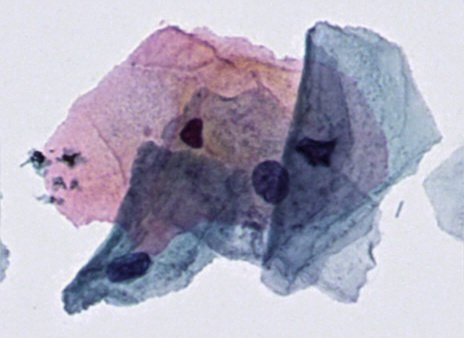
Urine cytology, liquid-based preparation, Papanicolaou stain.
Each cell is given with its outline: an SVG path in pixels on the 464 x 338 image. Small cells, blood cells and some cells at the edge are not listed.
Superficial squamous epithelial cell at d="M43 181L48 200L78 229H83L92 222L122 226L130 233L131 248L135 257L141 259L151 258L164 251L178 234L194 229L201 218L258 231L272 227L301 231L315 221L365 203L375 183L388 176L385 137L372 108L353 78L330 64L313 58L281 60L275 52L255 47L242 39L218 38L201 27L193 29L189 35L180 26L153 32L131 55L119 61L94 89L71 105L65 119L48 138L44 148Z"
Superficial squamous epithelial cell at d="M355 26L340 29L319 20L307 32L303 79L286 142L276 207L261 273L267 286L282 297L294 296L316 284L322 278L331 256L367 231L384 196L403 178L418 172L422 158L442 139L432 108L415 87L404 48L398 43L387 41L375 33Z"
Superficial squamous epithelial cell at d="M195 90L180 115L167 123L161 136L163 148L153 167L152 203L158 221L187 231L223 259L250 262L261 270L272 266L285 282L302 280L343 305L356 303L360 298V290L368 285L369 272L376 269L373 250L381 242L382 212L379 211V205L317 151L267 89L250 88L243 94L224 97L208 89Z"
Superficial squamous epithelial cell at d="M244 184L210 155L198 151H171L159 145L143 148L134 161L130 187L120 206L112 232L62 293V305L67 313L78 315L98 302H106L114 307H130L146 299L168 295L184 288L229 241L246 196Z"
4 superficial squamous cells.